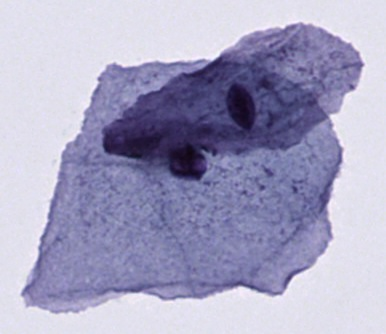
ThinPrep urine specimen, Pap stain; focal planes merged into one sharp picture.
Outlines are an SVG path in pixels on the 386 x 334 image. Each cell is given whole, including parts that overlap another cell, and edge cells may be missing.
1. Superficial squamous cell: d="M361 55L351 44L315 24L289 23L279 29L246 34L224 48L217 59L198 72L178 74L165 83L159 92L139 95L135 105L124 111L121 119L113 121L102 130L105 153L131 155L154 167L169 163L189 167L196 158L203 156V151L216 153L223 158L241 157L259 148L284 152L297 146L307 133L327 117L337 115L345 95L354 93L359 88L364 67Z"
2. Superficial squamous cell: d="M315 95L299 84L284 81L259 67L227 55L213 63H146L137 67L108 65L101 73L91 104L83 115V131L61 153L59 177L49 206V218L39 241V257L21 294L23 303L52 313H79L125 293H146L165 300L201 299L233 287H249L273 297L282 295L293 276L318 260L333 236L327 207L333 193V182L341 167L343 152L329 117L318 104Z"
In this view: 2 superficial squamous cells.